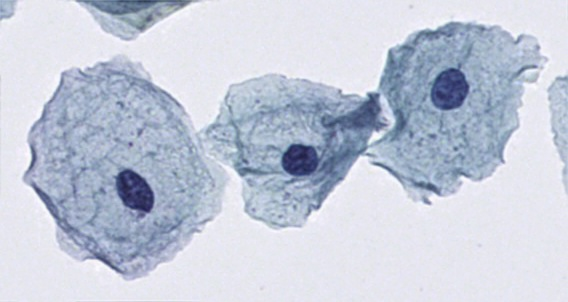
Touching or overlapping cells in a urine cytology slide.
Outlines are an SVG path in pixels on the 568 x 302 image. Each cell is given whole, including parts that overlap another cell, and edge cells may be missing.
1. Superficial squamous cell: d="M532 36L514 37L501 27L458 21L446 23L438 29L414 31L407 40L388 53L380 81V93L391 108L394 125L368 147L367 159L396 177L408 195L419 203H426L434 197L454 195L463 179L482 181L493 174L502 163V151L507 140L518 128V110L524 86L539 78L546 64L538 41Z"
2. Superficial squamous cell: d="M378 94L350 95L330 85H320L306 79H290L278 73L248 79L234 84L227 90L219 114L199 132L196 145L204 155L224 165H230L240 176L242 203L246 214L274 229L301 227L321 206L330 191L348 175L368 145L372 133L387 127L388 118Z"
3. Superficial squamous cell: d="M117 55L86 69L73 67L65 70L57 90L44 107L41 118L30 129L28 143L32 151V163L24 174V181L34 189L56 222V239L64 252L78 261L97 259L124 278L134 280L148 275L158 265L177 256L195 234L220 213L223 193L228 185V174L218 161L207 157L197 145L192 121L183 106L170 93L154 84L143 66L124 55Z"
3 superficial squamous cells.